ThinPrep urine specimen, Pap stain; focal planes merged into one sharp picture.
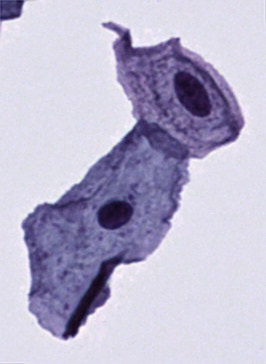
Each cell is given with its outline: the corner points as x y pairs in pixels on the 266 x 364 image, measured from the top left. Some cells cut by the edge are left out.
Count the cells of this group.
Cells identified: 2 superficial squamous cells.
Superficial squamous cell at [116 28 117 80 131 100 133 114 141 130 157 151 177 160 203 158 237 138 245 119 234 92 219 70 200 55 186 49 177 36 161 44 137 48 132 44 131 35 121 26]
Superficial squamous cell at [161 125 152 122 136 125 109 154 95 162 84 179 59 201 39 205 23 220 21 228 31 264 31 290 27 305 48 333 62 340 73 338 93 312 109 300 109 278 116 266 123 262 139 262 145 259 169 232 171 218 179 207 183 187 191 177 189 154 185 144]